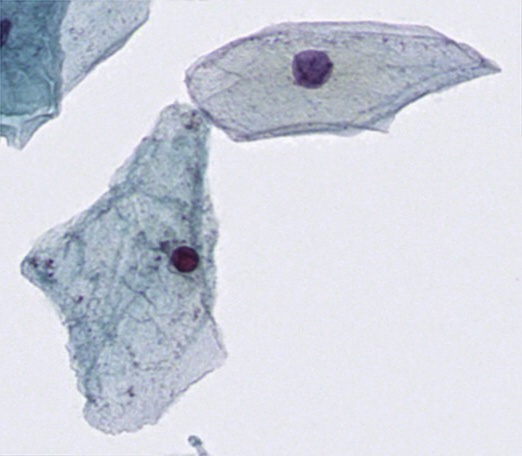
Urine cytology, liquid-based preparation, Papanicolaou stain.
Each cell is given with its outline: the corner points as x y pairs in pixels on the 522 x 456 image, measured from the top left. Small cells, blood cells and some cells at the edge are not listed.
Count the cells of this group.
2 superficial squamous cells.
Superficial squamous cell at [501 68 467 44 447 38 425 26 386 24 373 20 282 22 238 38 201 56 192 63 185 74 185 86 195 106 212 125 237 142 256 142 279 136 352 136 363 130 385 132 391 126 395 114 408 103 467 80 493 76]
Superficial squamous cell at [183 102 173 102 160 111 150 133 141 140 127 162 113 172 108 192 94 205 65 224 59 224 41 235 21 264 22 274 47 294 67 329 70 364 76 375 77 386 87 400 83 417 95 430 105 434 136 432 155 423 189 386 218 368 227 359 223 336 213 318 213 306 217 298 215 247 219 238 219 221 207 185 209 120 197 108]